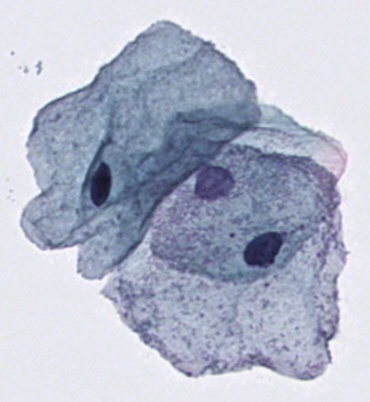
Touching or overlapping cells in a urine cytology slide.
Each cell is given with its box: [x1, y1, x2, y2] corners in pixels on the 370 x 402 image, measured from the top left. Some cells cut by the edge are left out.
Superficial squamous epithelial cell at [21, 21, 259, 279]
Superficial squamous epithelial cell at [148, 103, 348, 286]
Superficial squamous epithelial cell at [103, 135, 347, 381]
3 superficial squamous cells.